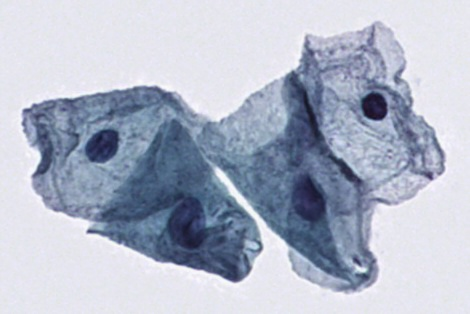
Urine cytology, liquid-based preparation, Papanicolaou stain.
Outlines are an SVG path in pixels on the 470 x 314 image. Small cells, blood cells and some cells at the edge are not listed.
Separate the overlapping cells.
In this view: 4 superficial squamous cells.
- d="M305 35L299 65L285 79L290 140L324 164L350 192L361 200L375 205L379 203L392 207L401 204L441 176L445 171L443 147L439 144L435 129L413 111L411 87L403 77L407 66L405 55L390 28L381 21H375L364 29L332 37Z": superficial squamous epithelial cell
- d="M212 123L191 110L177 93L149 85L37 103L23 109L21 113V128L25 139L41 153V163L31 177L33 191L52 211L92 223L137 221L165 213L178 204L189 189L193 174L203 160L199 149V137L211 129Z": superficial squamous epithelial cell
- d="M293 71L248 97L231 116L206 127L197 139V146L209 163L228 176L267 227L289 246L291 267L296 274L333 291L358 293L371 286L379 275L378 264L371 249V221L377 201L363 181L330 146L321 125L315 90L308 80Z": superficial squamous epithelial cell
- d="M171 124L162 130L129 181L93 219L89 231L158 261L178 263L209 271L229 280L241 281L248 276L263 249L259 226L216 175L215 169L207 163L198 148L193 131L182 123Z": superficial squamous epithelial cell